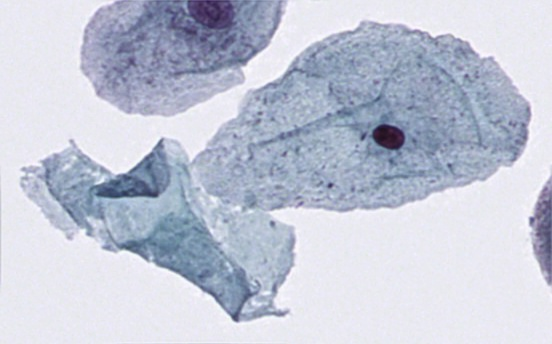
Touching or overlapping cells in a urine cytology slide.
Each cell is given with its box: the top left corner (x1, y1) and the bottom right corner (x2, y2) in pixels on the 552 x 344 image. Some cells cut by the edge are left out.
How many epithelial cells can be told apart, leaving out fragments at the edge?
In this view: 2 superficial squamous cells.
Superficial squamous cells: x1=192, y1=20, x2=532, y2=212; x1=20, y1=137, x2=298, y2=323